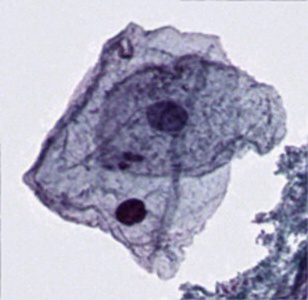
Urine cytology, liquid-based preparation, Papanicolaou stain.
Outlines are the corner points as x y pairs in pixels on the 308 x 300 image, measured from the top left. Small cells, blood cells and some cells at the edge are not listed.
- [283 108 278 98 252 70 226 60 193 54 179 56 153 65 103 93 100 98 98 156 106 167 122 173 163 172 202 177 238 155 275 146 284 130]: superficial squamous epithelial cell
- [132 23 103 46 98 62 85 74 72 94 65 112 46 134 40 154 23 175 23 182 41 203 60 217 74 224 104 230 122 242 133 259 144 269 156 274 157 267 164 257 175 256 179 260 183 259 185 249 194 242 210 216 222 204 230 183 230 161 252 150 269 151 283 138 286 125 284 108 276 90 268 84 257 82 232 64 217 36 184 34 173 26 146 30]: superficial squamous epithelial cell
Cells identified: 2 superficial squamous cells.